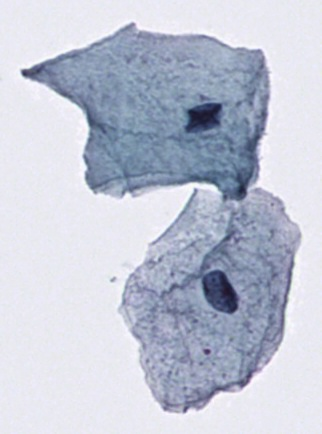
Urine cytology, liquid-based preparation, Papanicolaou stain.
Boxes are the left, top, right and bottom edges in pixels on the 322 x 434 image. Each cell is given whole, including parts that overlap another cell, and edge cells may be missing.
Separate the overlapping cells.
2 superficial squamous cells.
- left=23, top=23, right=271, bottom=201: superficial squamous epithelial cell
- left=119, top=187, right=301, bottom=413: superficial squamous epithelial cell